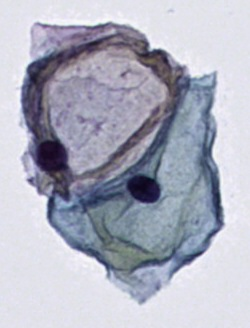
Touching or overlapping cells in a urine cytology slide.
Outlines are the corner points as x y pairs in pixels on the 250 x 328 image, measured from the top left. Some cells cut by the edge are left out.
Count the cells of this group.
In this view: 2 superficial squamous cells.
- [131 26 105 22 97 26 34 24 31 28 33 58 25 72 21 88 23 123 31 138 25 160 29 167 30 182 38 191 54 200 78 202 107 187 133 168 148 163 160 147 169 122 185 98 191 80 187 68 172 59 165 50 151 49 146 37]: superficial squamous cell
- [215 74 196 76 187 81 161 110 154 125 125 146 109 169 99 174 72 178 56 193 47 207 50 224 67 244 99 261 114 285 141 304 168 285 179 270 199 258 211 246 213 238 224 226 221 178 213 158 213 144 217 132 217 124 211 112 217 88]: superficial squamous cell